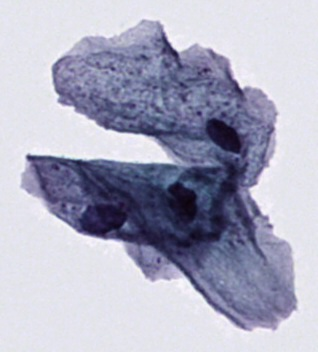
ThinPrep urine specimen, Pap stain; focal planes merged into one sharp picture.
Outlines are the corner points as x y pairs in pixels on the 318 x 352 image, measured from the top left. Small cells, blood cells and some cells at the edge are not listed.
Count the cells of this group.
3 superficial squamous cells.
Superficial squamous cell at [54 64 51 80 60 103 77 110 107 130 151 136 171 160 190 171 203 184 229 184 251 188 257 184 275 152 277 109 267 94 254 86 240 86 226 57 207 47 193 44 181 52 169 44 162 26 154 20 146 20 111 38 87 36]
Superficial squamous cell at [29 154 27 171 22 178 23 188 65 222 88 236 118 238 123 241 139 269 153 282 193 275 202 269 210 257 221 230 221 221 216 213 187 211 163 188 116 169 73 159 39 159 30 156 33 152]
Superficial squamous cell at [80 159 84 172 128 213 139 233 167 254 211 302 244 330 259 327 276 330 284 318 296 312 298 294 294 248 276 233 270 217 261 209 252 189 248 169 184 168]